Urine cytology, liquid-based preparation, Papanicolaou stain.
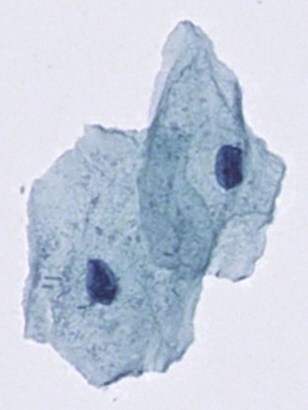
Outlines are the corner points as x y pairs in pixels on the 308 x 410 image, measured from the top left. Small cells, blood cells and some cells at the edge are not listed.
1. Superficial squamous cell: [183 21 175 26 164 44 162 67 154 83 152 122 144 133 144 159 138 172 140 233 146 251 158 266 194 277 210 273 227 281 244 281 251 276 266 248 266 231 276 217 276 199 284 181 286 165 282 157 272 152 248 128 242 112 242 91 234 73 216 57 213 46 201 28 192 21]
2. Superficial squamous cell: [164 125 150 125 143 131 88 125 75 146 33 182 30 191 27 233 30 273 22 297 24 337 30 341 52 345 94 387 106 387 122 377 137 377 150 371 164 373 182 357 194 339 194 313 202 293 202 279 214 253 217 230 214 215 186 168 184 144 174 131]
Cells identified: 2 superficial squamous cells.